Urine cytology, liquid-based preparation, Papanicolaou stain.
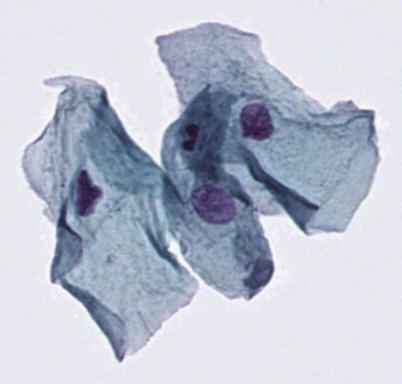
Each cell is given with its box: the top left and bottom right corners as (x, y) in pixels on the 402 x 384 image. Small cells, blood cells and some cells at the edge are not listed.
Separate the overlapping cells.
Cells identified: 3 superficial squamous cells.
Superficial squamous cells: (154, 23), (379, 236); (159, 92), (275, 300); (21, 76), (199, 365)